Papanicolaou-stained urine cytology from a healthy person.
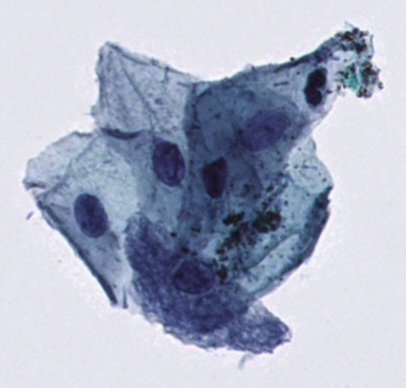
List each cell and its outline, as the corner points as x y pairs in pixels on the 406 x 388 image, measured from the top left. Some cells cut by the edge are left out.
- [371 32 362 28 347 29 313 49 234 76 189 85 185 101 190 168 175 229 178 242 184 251 196 253 235 224 262 198 279 171 311 134 348 82 367 66 374 51 375 37]: superficial squamous cell
- [106 43 97 56 93 75 92 123 100 140 128 161 132 172 135 207 162 227 194 244 224 242 233 238 254 219 266 197 265 175 241 124 236 102 224 89 209 79 180 71 140 52]: superficial squamous cell
- [226 80 199 82 189 101 185 117 185 134 189 147 191 183 175 226 172 228 165 226 145 208 131 222 127 233 127 254 135 270 131 287 143 316 162 325 183 308 198 302 212 300 221 309 237 310 250 301 271 294 310 257 329 218 329 196 333 180 329 170 319 160 310 134 300 127 284 104 268 98 246 96]: superficial squamous cell
- [72 132 47 146 42 153 27 162 23 184 46 220 66 237 78 257 107 290 114 307 131 308 129 279 132 268 148 278 158 277 181 251 181 245 170 228 151 211 165 195 165 189 153 167 155 142 146 132 124 132 98 128 93 132]: superficial squamous cell
- [136 232 131 248 128 289 133 306 147 320 183 340 226 346 250 353 280 352 277 349 291 339 295 323 284 312 229 278 204 253 165 240 149 230]: superficial squamous cell
In this view: 5 superficial squamous cells.